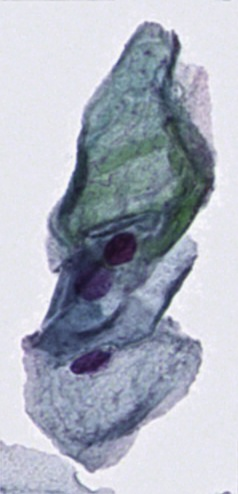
Papanicolaou-stained urine cytology from a healthy person.
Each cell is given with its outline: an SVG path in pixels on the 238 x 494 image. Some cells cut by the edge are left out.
Superficial squamous cell at d="M155 21H145L137 27L123 55L86 104L77 142V164L69 187L47 219V263L53 272L72 281H95L114 285L126 293L137 291L151 275L155 265L164 260L184 239L198 213L209 203L215 189L217 155L211 137V104L207 72L198 65L181 62L179 59V37Z"
Superficial squamous cell at d="M198 242L186 232L179 220L171 214L135 213L83 230L77 235L62 266L56 292L41 330L25 338L22 348L53 358L62 364L76 362L90 354L126 347L154 336L162 325L168 307L183 289L200 257Z"
Superficial squamous cell at d="M135 296H125L118 308L107 316L103 315L98 302L71 304L52 318L41 331L25 336L19 343L27 377L23 402L28 417L58 445L65 456L90 471L122 461L140 430L166 414L182 399L199 375L204 362L203 346L194 334H184L180 330L177 319L158 317L151 313L141 299Z"
In this view: 3 superficial squamous cells.